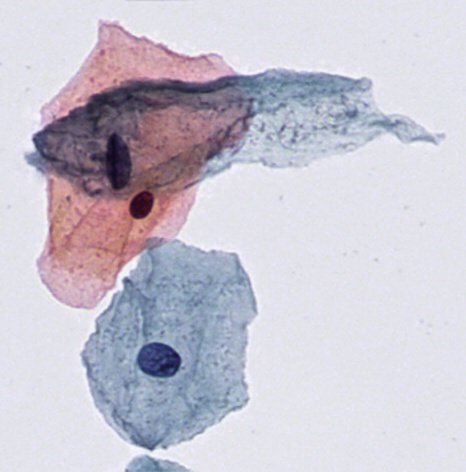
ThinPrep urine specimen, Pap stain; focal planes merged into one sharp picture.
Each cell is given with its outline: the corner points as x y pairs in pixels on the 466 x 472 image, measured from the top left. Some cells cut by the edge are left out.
1. Superficial squamous epithelial cell: [33 138 39 169 92 195 127 198 146 188 195 184 205 176 227 167 235 160 247 138 255 104 246 79 236 75 218 55 205 54 195 58 181 56 153 40 129 33 113 20 101 20 97 28 97 42 76 74 41 109 41 120 45 126]
2. Superficial squamous epithelial cell: [238 81 229 80 209 88 187 88 177 84 135 84 101 96 91 105 36 135 36 166 47 176 47 241 37 259 37 271 41 282 58 301 73 308 92 309 115 286 120 269 147 248 171 240 181 232 197 198 197 182 206 176 228 169 233 153 241 146 247 132 253 107 246 90]
3. Superficial squamous epithelial cell: [237 254 222 250 201 250 177 238 159 240 141 252 123 287 97 318 95 332 81 352 81 360 98 410 109 426 130 444 145 450 171 448 200 434 231 411 239 410 248 403 249 390 245 380 247 326 256 318 258 306 251 280]
In this view: 3 superficial squamous cells.